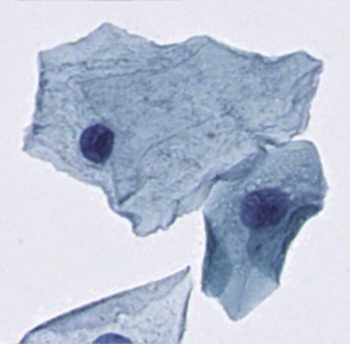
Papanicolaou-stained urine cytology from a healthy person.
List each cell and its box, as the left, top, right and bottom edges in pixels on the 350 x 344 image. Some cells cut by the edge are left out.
Superficial squamous cell at left=23, top=23, right=323, bottom=238
Superficial squamous cell at left=201, top=140, right=328, bottom=320
2 superficial squamous cells.